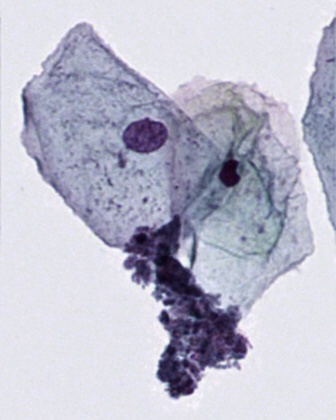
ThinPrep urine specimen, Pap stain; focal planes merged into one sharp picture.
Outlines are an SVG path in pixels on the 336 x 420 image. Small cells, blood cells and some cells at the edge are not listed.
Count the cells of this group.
Cells identified: 2 superficial squamous cells.
1. Superficial squamous epithelial cell: d="M83 24L62 39L54 54L45 61L42 74L29 77L25 91V123L22 130L26 149L38 161L41 174L79 220L107 245L124 246L129 241L134 226L162 228L172 223L177 216L184 240L213 217L225 201L233 185V168L213 142L185 116L159 84L142 72L124 65L110 48L106 38L88 24Z"
2. Superficial squamous epithelial cell: d="M196 77L172 93L165 100L159 113L160 138L168 173V196L174 210L179 237L199 284L203 289L222 293L223 308L239 306L240 313L246 314L283 273L304 263L316 253V242L312 236L307 185L301 172L306 148L293 114L285 102L244 82L232 85Z"